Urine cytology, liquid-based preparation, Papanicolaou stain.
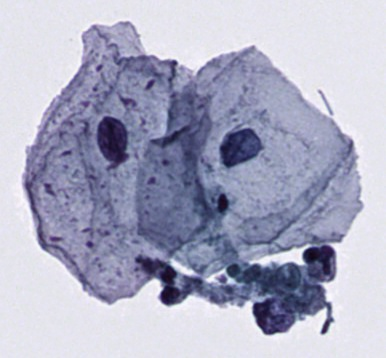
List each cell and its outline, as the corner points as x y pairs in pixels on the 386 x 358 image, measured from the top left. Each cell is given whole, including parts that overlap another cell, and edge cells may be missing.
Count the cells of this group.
In this view: 2 superficial squamous cells.
1. Superficial squamous epithelial cell: [128 21 109 27 94 25 85 32 85 51 81 68 45 111 35 143 27 149 27 165 23 174 23 187 31 207 38 244 57 257 90 296 105 303 133 297 159 273 165 258 193 241 211 236 219 228 217 213 199 168 201 153 211 132 207 101 197 87 194 72 175 59 159 59 145 53 141 48 134 25]
2. Superficial squamous epithelial cell: [254 47 223 54 204 64 192 82 172 97 169 103 169 125 165 135 145 150 135 184 137 225 143 238 163 255 173 255 177 258 193 247 208 245 229 259 254 261 269 253 310 243 338 243 344 239 353 219 363 210 357 153 350 138 333 119 307 103 295 85]